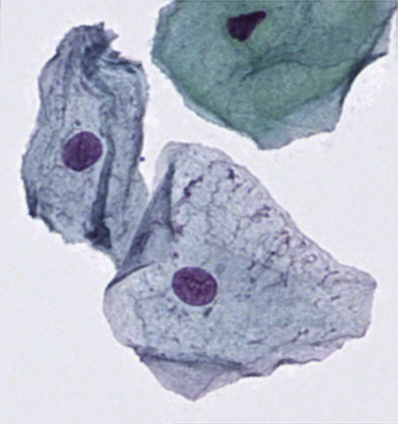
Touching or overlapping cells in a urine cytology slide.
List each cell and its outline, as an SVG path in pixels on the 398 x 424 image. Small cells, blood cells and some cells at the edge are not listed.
Superficial squamous epithelial cell at d="M77 26L59 42L57 51L43 66L39 76L41 106L35 130L29 138L21 161L25 202L29 214L59 234L66 243L87 242L110 257L121 269L131 270L144 263L145 248L151 242L165 238L169 232L168 223L152 212L149 190L139 170V159L145 142L143 118L149 100V83L141 62L123 57L112 48L115 34L111 29L102 24Z"
Superficial squamous epithelial cell at d="M161 150L155 168V191L143 224L117 261L118 273L105 286L103 314L118 343L133 350L167 390L191 400H199L201 396L235 383L245 376L259 378L269 375L284 364H306L324 360L348 340L365 335L371 323L373 294L377 288V282L371 274L343 266L330 253L309 240L247 168L235 164L219 149L193 142H171Z"
In this view: 2 superficial squamous cells.